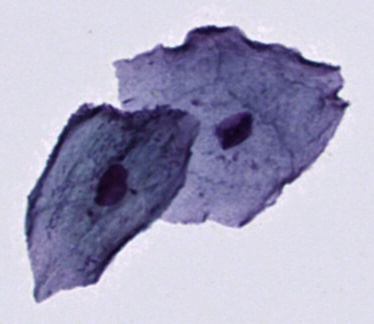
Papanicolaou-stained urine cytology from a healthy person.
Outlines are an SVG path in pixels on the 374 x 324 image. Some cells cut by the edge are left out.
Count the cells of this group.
Cells identified: 2 superficial squamous cells.
Superficial squamous epithelial cell at d="M117 60L113 67L117 76V98L122 108L123 130L127 138V164L133 179L156 214L174 224L217 222L241 228L250 223L258 213L276 201L285 185L302 175L315 162L349 106L345 98L339 95L343 86V73L339 67L309 61L296 49L283 44L254 42L245 37L239 28L231 26H200L188 33L185 42L180 46H157L133 58Z"
Superficial squamous epithelial cell at d="M192 117L173 108L121 110L111 104L92 102L75 110L61 132L27 202L25 234L35 282L33 296L36 301L43 302L61 290L93 286L120 249L131 238L148 229L163 216L185 183L191 161V147L197 134V123Z"